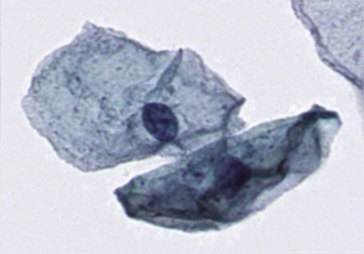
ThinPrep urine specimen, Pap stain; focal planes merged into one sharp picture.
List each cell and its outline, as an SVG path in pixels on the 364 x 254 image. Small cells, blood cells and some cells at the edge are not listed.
- d="M22 101V107L32 127L48 140L66 163L83 171H101L106 167L152 157H168L183 161L201 149L223 142L244 127L238 117L244 97L214 73L196 51L190 48L156 51L129 38L122 31L92 23L86 24L75 40L44 57L34 72L30 89Z": superficial squamous epithelial cell
- d="M342 123L338 113L324 107H313L302 115L275 119L220 139L178 163L160 165L152 171H146L119 188L114 195L130 219L186 233H209L225 229L260 213L278 197L316 173L330 154L334 137Z": superficial squamous epithelial cell
In this view: 2 superficial squamous cells.